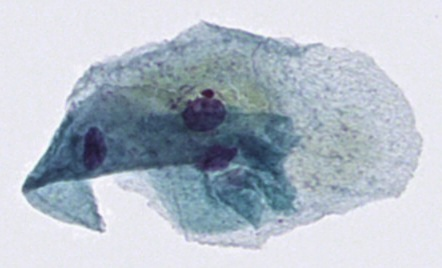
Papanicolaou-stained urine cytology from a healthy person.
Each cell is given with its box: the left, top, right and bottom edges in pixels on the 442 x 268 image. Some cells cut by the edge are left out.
Superficial squamous cells: left=69, top=22, right=423, bottom=250; left=22, top=85, right=297, bottom=233
Cells identified: 2 superficial squamous cells.